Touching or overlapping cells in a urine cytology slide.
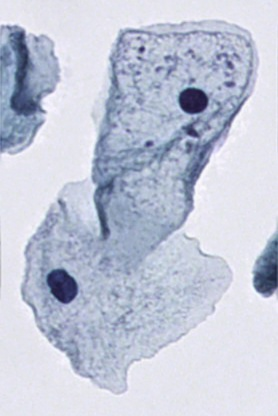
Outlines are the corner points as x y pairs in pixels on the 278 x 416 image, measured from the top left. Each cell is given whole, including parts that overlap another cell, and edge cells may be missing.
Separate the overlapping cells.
Cells identified: 2 superficial squamous cells.
- [235 24 222 20 189 20 177 24 125 28 117 34 109 56 109 86 104 99 93 114 97 125 97 142 91 176 95 184 93 201 108 238 134 258 145 256 161 238 185 222 193 206 193 188 199 174 215 150 225 142 233 118 255 87 259 62 255 43 247 31]: superficial squamous cell
- [69 182 61 188 57 200 48 209 42 224 25 248 25 273 21 282 21 296 35 314 37 328 41 334 67 355 79 376 88 378 109 392 123 394 127 388 128 367 135 360 156 355 160 349 209 318 233 276 223 258 204 253 197 238 172 227 152 203 143 199 126 182 113 180 97 186 90 182]: superficial squamous cell